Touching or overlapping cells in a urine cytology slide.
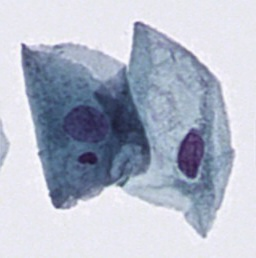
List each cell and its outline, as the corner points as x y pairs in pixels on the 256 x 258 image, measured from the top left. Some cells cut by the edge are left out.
Superficial squamous epithelial cell at [25 45 22 47 24 86 36 129 38 157 43 165 53 206 67 211 78 202 91 199 110 185 122 185 131 176 146 169 150 163 150 147 138 109 134 105 125 66 118 59 102 51 75 43]
Superficial squamous epithelial cell at [135 20 132 60 98 158 97 178 103 184 119 187 137 200 181 212 199 236 206 239 223 203 237 158 237 151 232 144 223 87 217 76 196 54 157 27]
Cells identified: 2 superficial squamous cells.